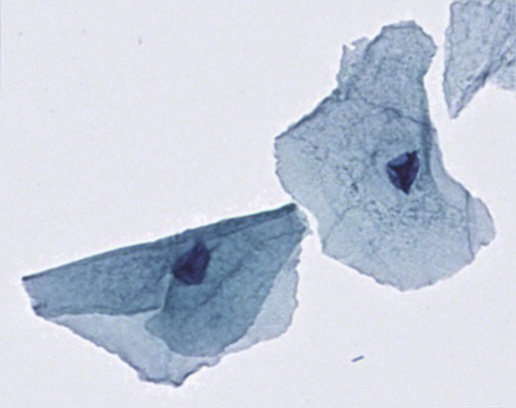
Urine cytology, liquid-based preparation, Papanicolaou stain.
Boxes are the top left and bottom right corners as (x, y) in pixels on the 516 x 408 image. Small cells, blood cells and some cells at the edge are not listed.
1. Superficial squamous epithelial cell: (274, 20), (494, 290)
2. Superficial squamous epithelial cell: (22, 204), (310, 388)
In this view: 2 superficial squamous cells.